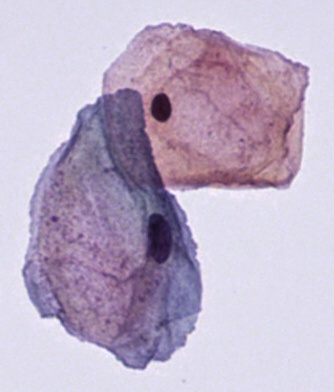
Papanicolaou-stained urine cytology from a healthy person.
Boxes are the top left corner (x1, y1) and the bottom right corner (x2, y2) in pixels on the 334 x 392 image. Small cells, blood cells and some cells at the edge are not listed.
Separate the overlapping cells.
In this view: 2 superficial squamous cells.
- x1=97, y1=24, x2=309, y2=192: superficial squamous epithelial cell
- x1=23, y1=90, x2=203, y2=370: superficial squamous epithelial cell